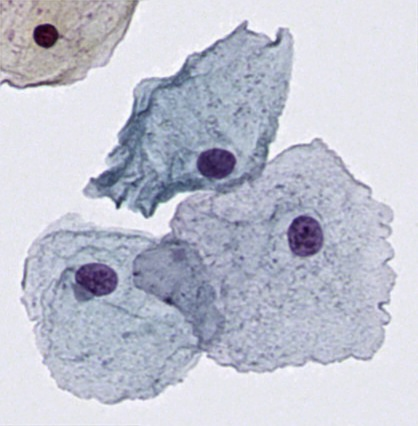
Touching or overlapping cells in a urine cytology slide.
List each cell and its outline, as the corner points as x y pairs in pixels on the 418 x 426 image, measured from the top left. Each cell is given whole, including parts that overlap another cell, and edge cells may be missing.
Superficial squamous cell at [290 32 279 29 270 37 253 31 245 23 205 51 191 53 182 68 172 76 149 77 139 81 133 91 133 111 117 135 119 144 107 155 107 171 85 186 84 195 90 199 109 197 119 207 125 207 136 215 151 217 160 203 177 193 207 191 216 195 227 195 257 179 267 165 269 146 277 135 279 117 289 93 293 62 293 39]
Superficial squamous cell at [319 139 287 148 262 168 217 189 201 189 185 197 171 219 170 233 141 255 135 264 135 275 142 286 187 317 206 353 222 367 241 373 270 373 283 367 299 367 311 361 366 361 376 355 385 341 385 329 391 322 387 305 396 282 395 272 389 264 395 255 389 241 393 213 387 205 375 201 368 185 352 176 340 157]
Superficial squamous cell at [67 213 49 225 35 239 25 260 21 301 29 319 35 323 35 343 41 351 43 361 55 383 79 398 116 405 129 399 156 397 167 387 183 381 199 362 202 353 218 340 222 333 223 318 215 301 215 289 207 266 193 247 174 235 157 239 139 229 99 227 85 221 79 213]
Cells identified: 3 superficial squamous cells.